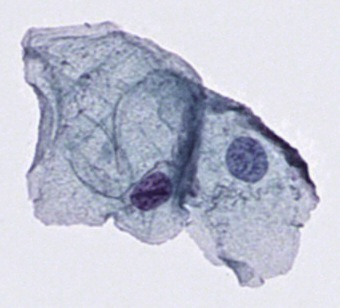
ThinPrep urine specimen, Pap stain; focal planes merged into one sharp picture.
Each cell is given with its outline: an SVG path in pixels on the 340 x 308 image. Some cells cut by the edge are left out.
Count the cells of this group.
Cells identified: 2 superficial squamous cells.
Superficial squamous cell at d="M30 28L22 39L24 78L35 92L40 106L38 141L32 165L26 176L34 216L44 224L52 226H104L113 220L120 229L141 236L144 242H166L175 237L186 226L188 202L196 187V163L204 117V87L196 70L154 41L128 34L113 22Z"
Superficial squamous cell at d="M196 88L184 99V126L170 166L176 196L186 211V232L211 263L229 267L241 285L256 288L264 280L291 270L300 247V230L308 224L312 212L318 207L320 196L306 160L294 146L271 131L248 107L218 92Z"